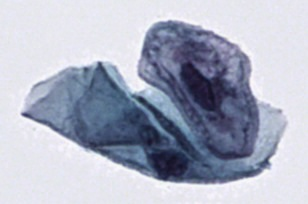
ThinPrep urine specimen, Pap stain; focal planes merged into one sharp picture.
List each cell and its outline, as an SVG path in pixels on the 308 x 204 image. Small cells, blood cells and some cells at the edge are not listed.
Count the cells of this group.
Cells identified: 2 superficial squamous cells.
1. Superficial squamous epithelial cell: d="M152 24L146 32L140 62L136 68L137 74L169 96L182 122L180 136L183 141L204 156L221 160H239L250 156L255 149L258 136V103L250 92V59L236 44L208 29L176 20Z"
2. Superficial squamous epithelial cell: d="M22 106L25 117L47 125L91 152L154 180L174 184L211 186L251 178L269 171L286 127L283 114L277 109L270 107L266 125H263L256 111L254 135L250 145L241 150L221 152L206 132L185 122L168 96L158 90L131 93L121 71L109 62H97L84 68H68L38 82Z"